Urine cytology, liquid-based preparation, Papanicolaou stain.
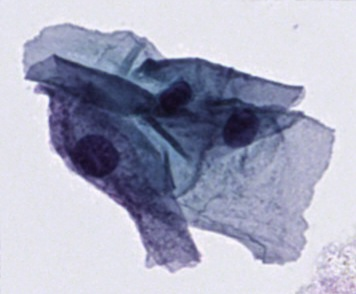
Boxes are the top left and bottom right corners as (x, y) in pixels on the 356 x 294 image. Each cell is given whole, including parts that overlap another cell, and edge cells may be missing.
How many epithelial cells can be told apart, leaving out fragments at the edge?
Cells identified: 3 superficial squamous cells.
1. Superficial squamous epithelial cell: (22, 23), (306, 215)
2. Superficial squamous epithelial cell: (48, 89), (200, 273)
3. Superficial squamous epithelial cell: (146, 99), (336, 265)